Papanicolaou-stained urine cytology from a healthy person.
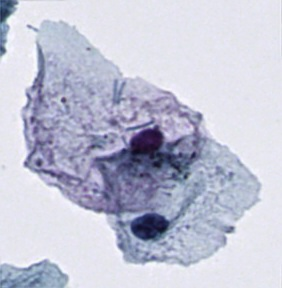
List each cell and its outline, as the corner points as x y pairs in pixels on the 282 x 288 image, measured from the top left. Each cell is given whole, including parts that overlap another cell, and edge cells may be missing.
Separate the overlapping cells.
Cells identified: 2 superficial squamous cells.
Superficial squamous epithelial cell at [47 20 39 26 39 72 27 90 29 99 21 114 27 142 25 166 43 182 57 187 82 208 94 212 121 212 136 216 167 214 174 195 200 162 211 139 203 126 203 116 183 106 170 92 157 89 141 78 125 78 115 64 105 59 73 26 58 20]
Superficial squamous epithelial cell at [261 182 234 153 214 141 207 132 200 132 162 148 141 150 130 147 119 150 97 162 97 172 105 189 107 220 113 228 124 260 131 264 161 262 176 266 193 266 217 254 227 244 243 214 260 200]